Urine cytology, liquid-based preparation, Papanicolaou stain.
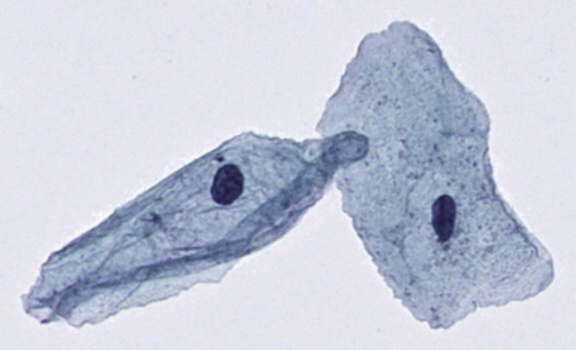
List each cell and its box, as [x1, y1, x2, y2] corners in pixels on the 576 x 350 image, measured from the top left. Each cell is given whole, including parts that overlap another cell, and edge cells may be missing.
Superficial squamous cell at [316, 21, 554, 329]
Superficial squamous cell at [22, 131, 362, 327]
Cells identified: 2 superficial squamous cells.